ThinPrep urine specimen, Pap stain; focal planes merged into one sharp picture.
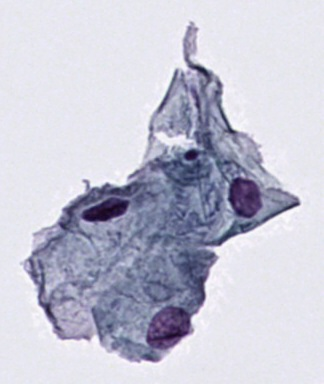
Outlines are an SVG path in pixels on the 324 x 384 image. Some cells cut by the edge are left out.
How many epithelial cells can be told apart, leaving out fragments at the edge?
In this view: 3 superficial squamous cells.
1. Superficial squamous cell: d="M191 22L186 26L183 57L157 103L153 118L154 131L147 141L137 170L136 186L174 232L197 248L217 247L291 214L302 206V199L265 169L252 138L233 126L225 106L222 85L218 77L205 66L199 49V26Z"
2. Superficial squamous cell: d="M205 153L197 152L187 162H172L158 156L148 157L124 186L104 184L84 191L66 204L56 225L33 234L32 252L22 267L36 286L38 304L58 338L87 340L98 336L106 344L118 336H143L152 320L162 310L203 290L216 257L182 232L176 191L184 186L193 185L209 173L212 166Z"
3. Superficial squamous cell: d="M169 226H163L152 236L122 278L105 288L93 302L97 338L108 352L120 358L150 363L161 362L160 366L192 338L197 328L196 315L207 302L216 255L197 238Z"